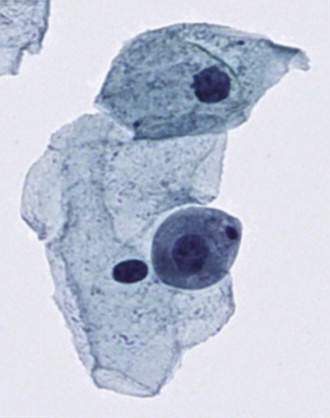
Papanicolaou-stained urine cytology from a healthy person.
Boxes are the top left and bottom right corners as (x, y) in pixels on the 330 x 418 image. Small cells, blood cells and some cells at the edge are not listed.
1. Superficial squamous cell: (95, 23), (309, 141)
2. Superficial squamous cell: (21, 113), (241, 397)
3. Superficial squamous cell: (149, 207), (241, 291)
In this view: 3 superficial squamous cells.